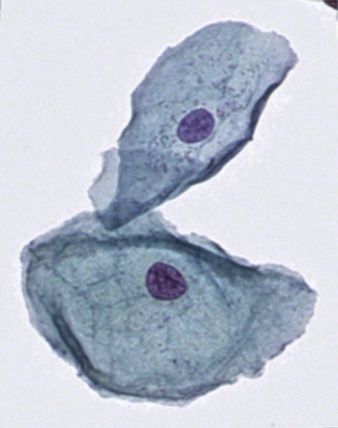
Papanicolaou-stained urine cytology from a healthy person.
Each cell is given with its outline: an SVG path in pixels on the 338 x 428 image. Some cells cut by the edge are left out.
1. Superficial squamous epithelial cell: d="M287 39L280 34L257 31L244 22L229 20L209 24L177 46L167 48L132 94L133 115L130 124L119 136L117 149L107 150L103 154V171L89 190L91 204L98 209L101 220L111 228H119L121 224L179 196L190 186L211 178L245 148L255 132L268 97L297 64V54Z"
2. Superficial squamous epithelial cell: d="M19 256L23 264L21 289L30 322L50 347L66 359L93 390L105 398L185 406L207 392L235 383L241 378H259L265 370V364L302 335L317 302L314 290L297 272L280 264L255 266L244 258L227 254L221 246L205 236H183L155 210L127 214L117 208L104 212H83L31 240Z"
2 superficial squamous cells.